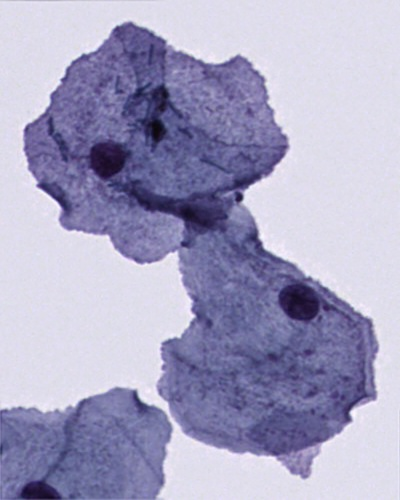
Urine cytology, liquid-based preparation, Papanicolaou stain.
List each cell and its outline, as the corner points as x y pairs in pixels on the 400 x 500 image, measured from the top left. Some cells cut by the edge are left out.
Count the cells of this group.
Cells identified: 2 superficial squamous cells.
- [128 22 113 29 108 40 98 50 76 59 68 67 50 98 47 110 27 126 24 132 24 151 28 168 38 185 61 206 60 224 64 228 88 234 106 234 120 254 147 264 169 255 191 236 220 226 240 202 240 192 254 182 266 178 288 154 290 143 285 133 278 128 274 112 268 104 268 92 262 74 244 57 234 56 221 64 200 62 184 51 170 47 148 28]: superficial squamous epithelial cell
- [190 192 176 199 175 207 184 225 184 238 178 250 179 272 186 285 195 317 182 337 168 339 162 345 164 368 157 378 156 386 175 420 191 439 218 447 229 454 281 456 281 463 289 472 305 478 313 472 322 445 349 425 352 415 358 408 378 397 376 360 379 344 374 324 342 296 331 292 301 272 288 259 266 248 257 237 254 223 242 205 212 189]: superficial squamous epithelial cell